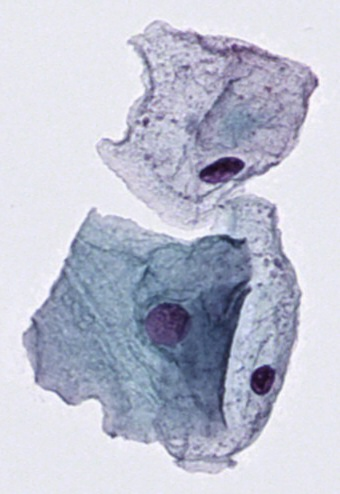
Urine cytology, liquid-based preparation, Papanicolaou stain.
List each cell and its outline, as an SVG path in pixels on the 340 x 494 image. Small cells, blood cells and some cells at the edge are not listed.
Superficial squamous epithelial cell at d="M153 21L142 35H136L130 41L142 61L144 91L126 117V132L116 141L100 140L96 149L110 170L167 226L183 231L218 227L226 210L241 195L242 186L249 180L268 173L291 154L298 143L300 129L308 113V101L318 83V77L306 65L278 57L252 43L220 35H201L191 29H175L164 21Z"
Superficial squamous epithelial cell at d="M245 193L230 197L222 205L221 233L199 237L191 243L155 256L134 301V329L146 356L150 387L156 399L152 433L178 467L191 473H224L235 468L236 455L256 441L271 417L298 341L300 287L294 268L282 247L276 207L261 197Z"
Superficial squamous epithelial cell at d="M92 209L78 229L47 299L32 315L31 322L22 334V341L36 382L41 388L58 394L69 405H78L90 399L100 401L104 410L102 430L106 435L139 443L158 441L176 459L197 435L216 437L222 433L226 376L234 339L254 275L252 250L244 239L230 233L206 235L188 243L164 233L150 231L126 218L103 215Z"
3 superficial squamous cells.